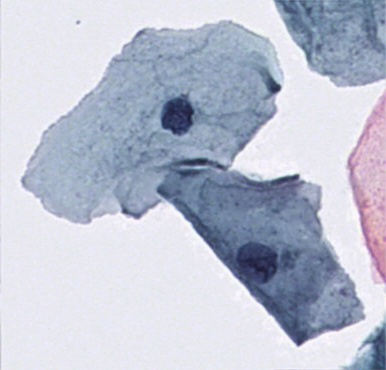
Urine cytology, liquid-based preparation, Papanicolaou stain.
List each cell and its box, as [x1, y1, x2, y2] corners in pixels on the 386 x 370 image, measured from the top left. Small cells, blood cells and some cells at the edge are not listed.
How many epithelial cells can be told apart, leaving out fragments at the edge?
In this view: 2 superficial squamous cells.
Superficial squamous epithelial cell at [21, 21, 283, 225]
Superficial squamous epithelial cell at [161, 163, 365, 345]